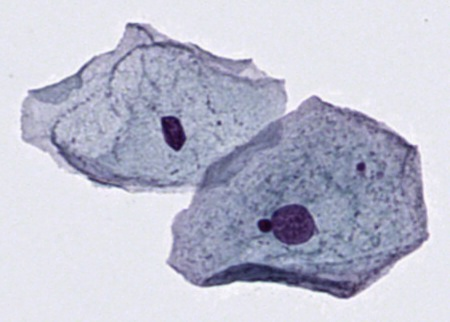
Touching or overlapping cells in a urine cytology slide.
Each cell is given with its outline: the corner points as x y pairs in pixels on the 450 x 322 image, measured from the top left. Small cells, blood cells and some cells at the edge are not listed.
- [21 107 23 141 46 152 61 169 83 174 103 187 119 187 131 193 186 193 217 189 228 184 243 171 255 153 273 146 280 140 287 109 287 89 282 80 265 75 247 59 217 57 193 43 170 39 150 25 131 23 125 27 121 43 113 50 97 55 84 64 79 72 65 80 29 91]: superficial squamous epithelial cell
- [419 149 371 117 351 109 335 107 317 97 310 97 288 116 265 127 253 140 211 167 194 193 189 207 181 209 171 223 173 243 167 262 188 282 198 287 213 287 239 281 268 281 327 293 339 299 351 299 379 281 395 263 421 247 429 237]: superficial squamous epithelial cell
2 superficial squamous cells.